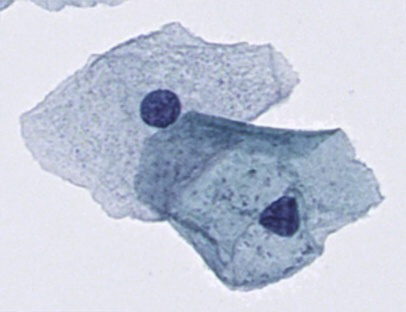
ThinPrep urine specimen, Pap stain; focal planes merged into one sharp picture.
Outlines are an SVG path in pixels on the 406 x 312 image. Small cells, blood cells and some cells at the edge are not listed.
- d="M271 44L245 42L213 44L193 35L179 23L171 22L159 30L135 36L103 54L95 55L82 69L62 81L39 104L21 116L23 141L42 168L89 190L93 200L110 217L129 216L147 222L166 220L178 209L190 189L223 156L241 144L254 122L271 108L283 104L298 84L299 76Z": superficial squamous epithelial cell
- d="M135 180L137 196L149 216L154 220L169 221L201 254L215 276L226 287L236 292H252L291 277L322 255L325 240L329 234L349 225L383 202L375 174L357 158L354 147L341 128H265L209 114H183L173 124L159 130L143 150Z": superficial squamous epithelial cell
Cells identified: 2 superficial squamous cells.